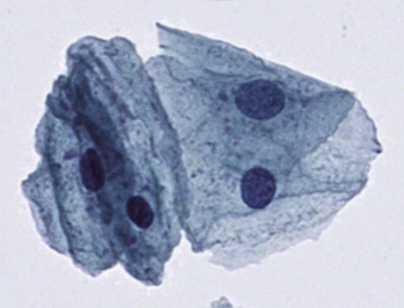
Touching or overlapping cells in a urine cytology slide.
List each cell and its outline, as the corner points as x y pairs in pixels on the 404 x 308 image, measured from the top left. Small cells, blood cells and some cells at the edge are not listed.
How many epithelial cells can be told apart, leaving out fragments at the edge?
In this view: 4 superficial squamous cells.
1. Superficial squamous cell: [154 22 158 31 156 57 169 94 171 115 185 133 191 158 204 180 211 206 221 214 256 213 273 203 280 189 288 184 283 185 293 166 327 141 344 124 356 105 357 99 351 92 334 88 305 72 286 68 245 49 220 43 206 36]
2. Superficial squamous cell: [130 80 130 94 138 109 144 137 158 172 159 192 163 202 182 227 190 251 208 254 215 266 247 267 294 243 316 240 366 190 368 171 381 155 381 145 374 139 366 114 354 99 343 94 297 92 262 79 226 78 189 68 178 60 164 57 147 58]
3. Superficial squamous cell: [88 36 74 42 66 52 64 96 71 118 89 146 84 158 84 179 88 188 90 212 100 222 126 272 143 284 158 286 164 277 164 266 180 242 190 204 188 183 182 170 180 141 156 85 133 44 121 36 110 40]
4. Superficial squamous cell: [69 72 60 76 46 98 46 110 34 136 34 148 42 160 22 183 22 194 31 208 37 232 53 250 68 254 74 264 86 273 98 276 122 260 134 237 130 212 141 201 142 176 127 149 120 122 107 102 88 80]